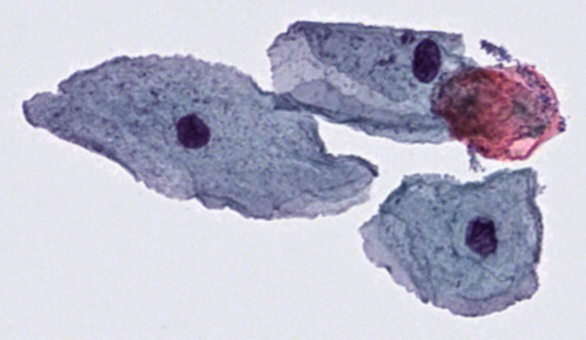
Touching or overlapping cells in a urine cytology slide.
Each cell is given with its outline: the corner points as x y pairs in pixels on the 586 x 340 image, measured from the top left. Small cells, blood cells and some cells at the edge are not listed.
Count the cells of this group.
In this view: 3 superficial squamous cells.
1. Superficial squamous epithelial cell: [267 49 267 60 271 65 271 82 281 102 285 106 307 110 333 124 344 124 363 134 403 144 442 144 451 140 464 142 477 128 481 104 473 91 473 84 479 66 474 59 464 54 465 42 459 34 419 32 375 24 295 22 276 37]
2. Superficial squamous epithelial cell: [23 104 23 115 31 126 49 131 65 142 117 162 157 193 177 200 197 198 209 209 229 208 247 218 274 220 343 214 365 202 369 196 371 182 377 174 376 165 355 154 330 153 319 136 319 124 314 116 295 97 281 92 267 92 249 74 229 64 203 62 195 56 116 56 71 75 59 84 55 94 37 94]
3. Superficial squamous epithelial cell: [537 175 533 170 501 170 481 182 459 182 447 174 411 174 383 200 379 212 360 225 363 253 369 262 387 270 397 284 422 302 444 308 464 318 482 318 501 312 515 302 529 300 539 290 537 266 543 250 543 217 535 202 539 190]